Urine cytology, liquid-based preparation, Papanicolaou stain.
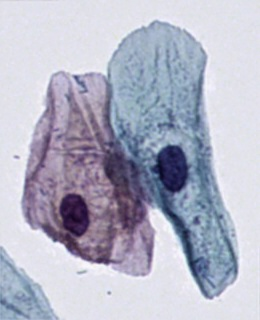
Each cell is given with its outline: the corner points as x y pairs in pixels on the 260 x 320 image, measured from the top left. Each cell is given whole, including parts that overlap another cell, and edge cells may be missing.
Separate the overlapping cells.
2 superficial squamous cells.
1. Superficial squamous cell: [154 21 127 35 110 60 107 71 110 143 104 156 106 174 119 188 162 212 178 237 195 284 204 297 213 300 238 276 238 239 233 218 222 202 214 172 204 105 204 72 208 57 186 30 162 21]
2. Superficial squamous cell: [56 72 48 83 44 111 36 122 30 143 22 194 22 215 31 227 62 243 70 253 82 260 104 264 114 271 130 276 148 276 152 270 156 232 148 216 148 200 142 171 125 145 118 140 112 127 110 82 99 72]